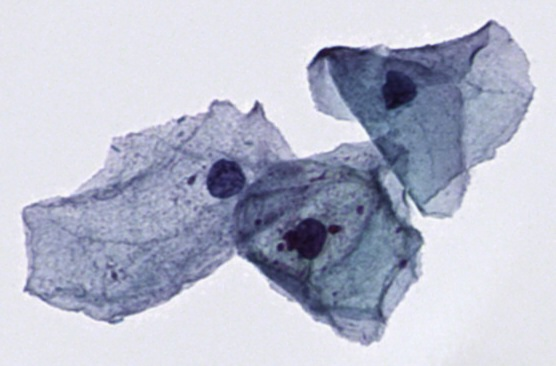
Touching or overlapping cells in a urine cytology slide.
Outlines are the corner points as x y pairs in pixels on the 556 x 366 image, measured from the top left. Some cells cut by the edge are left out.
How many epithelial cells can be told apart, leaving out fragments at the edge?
3 superficial squamous cells.
- [494 21 488 21 476 32 437 45 391 49 385 45 326 47 310 61 308 85 316 107 338 119 352 117 374 139 390 169 403 182 413 204 426 217 447 219 458 211 470 182 468 169 477 163 490 161 496 151 512 139 534 96 534 87 528 77 526 53 518 47 510 33]: superficial squamous epithelial cell
- [308 162 293 157 288 143 270 123 264 107 259 103 243 113 234 103 222 99 214 101 199 115 179 117 164 125 114 138 104 167 74 194 44 199 23 208 22 221 28 257 26 289 52 307 79 311 106 323 118 323 130 315 162 305 230 260 248 241 297 209 308 191]: superficial squamous epithelial cell
- [395 139 374 143 342 143 331 153 277 163 263 172 246 191 234 214 232 236 237 253 260 269 275 292 298 302 311 318 330 325 340 336 360 345 372 345 382 339 391 312 396 309 409 287 422 275 420 251 424 239 411 224 412 210 404 181 408 153]: superficial squamous epithelial cell